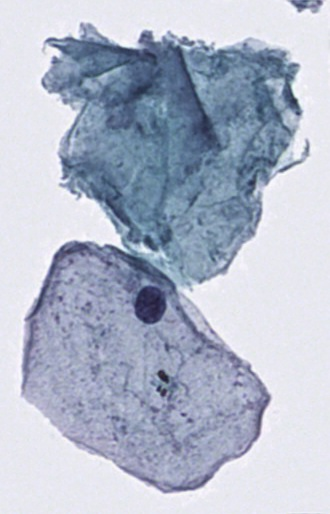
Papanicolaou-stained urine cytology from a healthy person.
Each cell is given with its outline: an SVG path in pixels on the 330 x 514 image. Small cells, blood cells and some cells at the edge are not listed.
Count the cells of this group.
2 superficial squamous cells.
Superficial squamous cell at d="M253 37L221 49L202 41L167 35L159 41L147 40L140 46L136 58L117 75L109 89L97 101H91L81 109L77 121L59 143V159L63 169L61 183L71 193L97 201L119 229L127 248L147 249L163 254L180 279L187 283H203L229 269L241 245L257 231L263 212L261 189L276 172L293 162L289 149L301 122V106L293 95V79L299 69L285 49L271 47Z"
Superficial squamous cell at d="M65 243L55 253L40 295L25 317L21 386L23 397L33 403L74 445L87 453L106 458L139 481L164 493L193 491L203 487L222 464L238 458L253 447L261 435V421L271 400V393L251 366L225 345L197 307L179 291L156 260L126 253L115 245H99L89 241Z"